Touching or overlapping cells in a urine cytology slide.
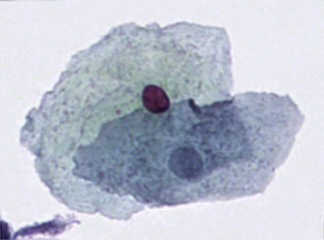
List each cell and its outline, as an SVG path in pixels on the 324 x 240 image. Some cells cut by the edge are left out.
Superficial squamous cell at d="M224 28L200 26L190 22H178L169 26L121 24L97 44L73 57L62 72L58 84L43 96L38 108L28 113L20 130V142L35 155V170L52 196L76 212L105 214L110 218L125 220L135 213L140 204L152 203L159 196L164 182L180 174L188 161L211 166L233 155L240 146L242 126L232 97L234 78L230 40Z"
Superficial squamous cell at d="M304 116L288 96L269 92H242L234 98L210 104L182 102L162 114L138 110L105 125L82 151L80 160L104 189L132 196L146 206H179L254 196L268 186L289 156Z"
2 superficial squamous cells.